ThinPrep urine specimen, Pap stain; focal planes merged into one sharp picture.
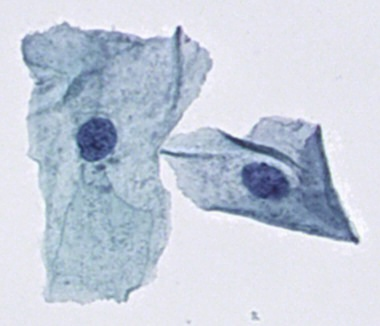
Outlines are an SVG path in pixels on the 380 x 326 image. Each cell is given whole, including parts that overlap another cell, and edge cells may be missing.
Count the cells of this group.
2 superficial squamous cells.
1. Superficial squamous cell: d="M60 23L40 33H29L22 42V54L34 83L26 120L30 139L28 156L40 167L38 182L46 200V229L42 239V261L46 269L44 299L49 303H91L101 299L124 303L132 291L153 281L156 263L168 242L170 193L160 178L158 149L182 113L199 95L211 69L212 60L210 55L180 28L169 37L143 39L118 31L78 29Z"
2. Superficial squamous cell: d="M162 145V157L174 172L178 189L206 211H223L316 237L358 243L353 225L332 183L322 131L316 123L288 117H266L255 124L244 139L213 127H204L189 133L174 134Z"